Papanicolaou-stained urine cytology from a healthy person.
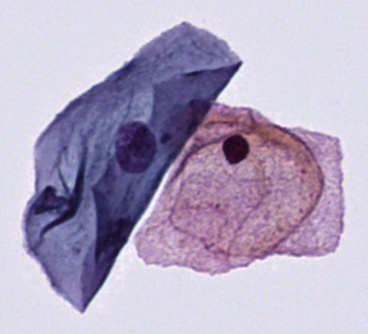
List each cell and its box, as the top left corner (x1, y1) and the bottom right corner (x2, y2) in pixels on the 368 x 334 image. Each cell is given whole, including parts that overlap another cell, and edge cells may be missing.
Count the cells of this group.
In this view: 2 superficial squamous cells.
1. Superficial squamous epithelial cell: x1=22, y1=22, x2=242, y2=313
2. Superficial squamous epithelial cell: x1=133, y1=100, x2=343, y2=274